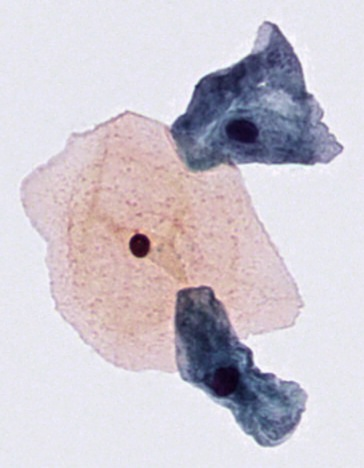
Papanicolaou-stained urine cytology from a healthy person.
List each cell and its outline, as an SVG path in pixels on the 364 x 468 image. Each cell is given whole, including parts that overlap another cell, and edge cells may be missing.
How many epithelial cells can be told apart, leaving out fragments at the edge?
3 superficial squamous cells.
1. Superficial squamous cell: d="M278 23L264 20L255 26L248 57L207 73L198 83L190 101L172 119L171 140L187 168L198 174L223 165L245 168H319L344 155L343 144L326 122L321 101L307 89L299 60L284 28Z"
2. Superficial squamous cell: d="M22 183L20 198L25 214L36 232L48 243L46 264L54 304L59 314L79 333L80 338L108 363L133 372H174L184 364H198L224 353L240 338L284 330L298 320L304 306L298 286L256 215L240 170L220 153L204 147L199 139L182 128H170L137 112L127 111L118 114L96 128L73 133L63 151L31 171Z"
3. Superficial squamous cell: d="M184 290L178 297L174 318L178 372L186 382L197 386L218 406L227 409L234 416L236 424L259 445L275 448L284 443L300 424L308 402L307 393L296 381L282 379L259 367L251 348L238 340L226 307L209 289Z"